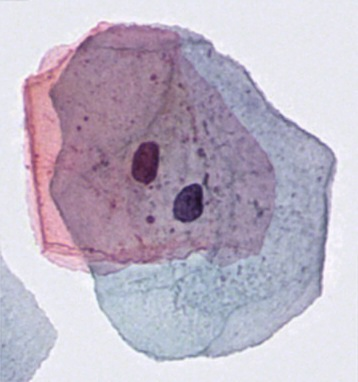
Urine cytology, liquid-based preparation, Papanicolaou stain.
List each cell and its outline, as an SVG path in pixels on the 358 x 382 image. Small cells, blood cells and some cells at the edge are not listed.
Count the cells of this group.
In this view: 2 superficial squamous cells.
1. Superficial squamous cell: d="M24 76L23 152L32 237L52 261L91 277H108L127 265L178 263L193 254L201 255L216 267H226L260 253L274 203V168L262 146L231 111L218 89L209 86L189 64L182 50L183 37L179 31L123 23H100L77 40L49 49L33 73Z"
2. Superficial squamous cell: d="M107 25L79 43L73 59L51 89V101L63 129V148L56 163L52 193L72 240L80 248L85 265L95 278L97 303L123 341L153 361L164 363L191 357H223L261 345L289 319L309 307L322 293L331 186L337 171L335 154L325 143L281 115L270 105L239 63L216 52L201 35L179 27L163 25Z"